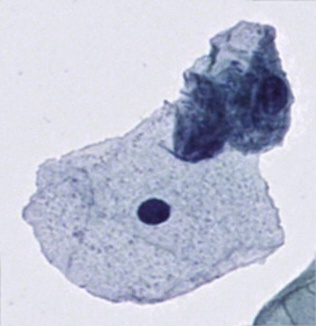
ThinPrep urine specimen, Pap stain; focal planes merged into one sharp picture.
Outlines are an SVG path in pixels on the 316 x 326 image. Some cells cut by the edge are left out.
1. Superficial squamous cell: d="M272 25L251 21L238 22L214 35L210 40V51L187 69L184 75L187 109L180 115L172 141L174 151L180 159L201 161L228 145L242 153L260 155L281 144L290 125L294 95L283 71L276 47V30Z"
2. Superficial squamous cell: d="M214 103L192 95L168 101L124 137H113L86 145L60 159H49L38 167L36 191L24 207L22 217L32 227L47 260L60 269L68 281L107 301L153 305L191 292L240 267L262 263L284 245L286 234L280 223V213L270 198L268 184L260 173L258 159L253 153L238 149L230 143L228 120Z"
In this view: 2 superficial squamous cells.